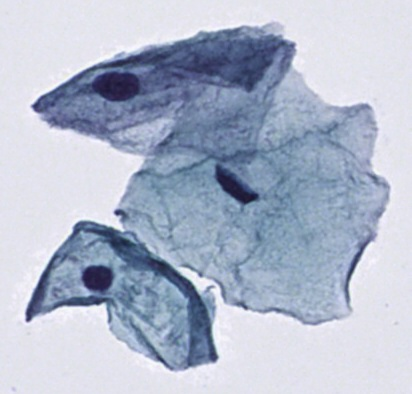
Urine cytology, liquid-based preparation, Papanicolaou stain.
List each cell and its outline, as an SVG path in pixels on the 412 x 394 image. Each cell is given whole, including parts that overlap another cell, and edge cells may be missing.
1. Superficial squamous cell: d="M296 48L284 37L281 25L274 21L260 27L202 31L194 37L177 42L146 45L138 51L120 53L108 61L84 69L67 83L42 96L32 107L39 118L54 129H70L86 137L108 141L122 153L149 158L187 151L204 157L230 159L251 152L257 145L260 129L270 110L272 91L291 68Z"
2. Superficial squamous cell: d="M191 104L179 116L172 133L147 156L141 170L135 172L126 186L116 213L127 234L164 263L215 281L220 287L223 299L235 307L257 313H281L308 325H321L326 321H342L352 313L348 292L350 276L363 251L375 237L378 219L390 198V186L387 181L372 170V154L378 134L372 107L366 103L346 107L324 103L308 89L301 74L289 65H277L252 87L220 88Z"
3. Superficial squamous cell: d="M26 309L27 319H33L58 307L104 305L108 309V325L117 338L129 348L160 362L172 371H185L190 367L209 365L218 360L212 335V323L218 302L214 292L198 291L188 277L150 253L134 235L94 221H82L75 225L71 235L50 259Z"
3 superficial squamous cells.